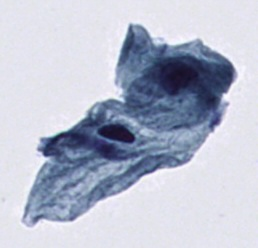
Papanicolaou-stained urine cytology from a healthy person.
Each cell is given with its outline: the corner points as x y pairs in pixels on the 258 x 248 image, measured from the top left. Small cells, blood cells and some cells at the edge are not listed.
1. Superficial squamous epithelial cell: [129 24 116 68 116 83 125 95 124 106 127 115 143 126 159 132 190 129 207 122 218 110 225 93 232 90 238 79 238 70 232 62 219 52 210 50 202 39 172 46 168 45 164 38 152 39 142 25]
2. Superficial squamous epithelial cell: [230 103 219 96 198 96 194 105 186 110 164 103 132 106 111 97 94 103 88 114 69 132 39 139 37 151 49 157 49 161 41 167 28 197 22 219 25 228 31 230 44 221 51 224 78 221 104 197 122 195 146 175 157 170 176 169 190 163 199 154 209 136 224 122]
2 superficial squamous cells.